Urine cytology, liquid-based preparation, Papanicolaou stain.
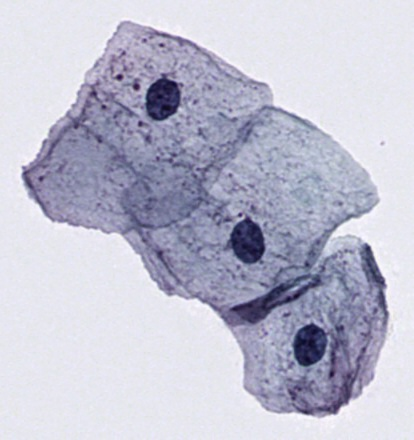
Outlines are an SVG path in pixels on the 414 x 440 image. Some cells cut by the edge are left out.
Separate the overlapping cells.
Cells identified: 3 superficial squamous cells.
1. Superficial squamous epithelial cell: d="M271 88L187 39L165 34L148 26L123 22L108 42L103 55L87 73L75 104L50 130L38 156L23 172L26 192L47 218L61 224L122 233L135 228L169 226L189 216L201 204L221 172L248 143L257 124L273 105Z"
2. Superficial squamous epithelial cell: d="M274 105L257 110L235 125L222 143L213 148L199 164H159L139 178L123 198L125 221L121 232L140 254L147 272L157 286L171 296L192 298L205 303L232 326L264 319L277 304L301 288L319 266L325 246L335 230L348 220L367 213L379 200V194L369 174L336 141L321 132L315 124Z"
3. Superficial squamous epithelial cell: d="M361 238L347 235L332 239L326 250L309 265L295 270L267 293L241 302L224 312V320L243 350V386L269 412L333 416L358 397L373 380L375 366L389 332V310L385 302V280L376 266L371 248Z"